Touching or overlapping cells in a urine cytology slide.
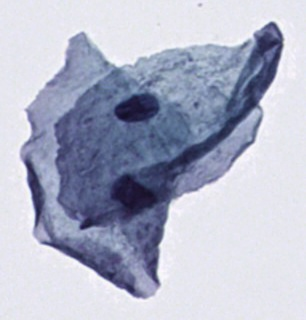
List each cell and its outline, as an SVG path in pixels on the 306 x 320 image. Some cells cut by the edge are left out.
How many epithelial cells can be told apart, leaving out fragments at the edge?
2 superficial squamous cells.
Superficial squamous cell at d="M278 26L268 24L241 46L207 44L163 50L158 54L145 56L131 66L115 69L89 86L53 129L57 145L53 161L55 193L61 207L86 226L128 224L173 198L194 192L223 176L257 136L263 118L261 98L275 78L279 56L283 50V35Z"
Superficial squamous cell at d="M80 31L69 41L61 71L27 111L32 134L21 153V160L30 179L33 237L39 246L65 253L136 299H149L161 285L158 279L160 251L168 225L170 204L191 151L193 122L185 109L146 87L109 55L87 31Z"